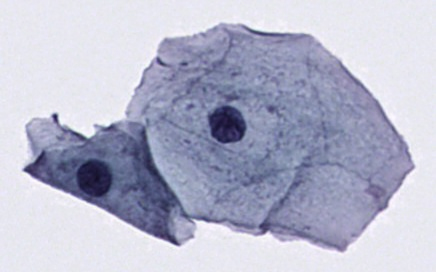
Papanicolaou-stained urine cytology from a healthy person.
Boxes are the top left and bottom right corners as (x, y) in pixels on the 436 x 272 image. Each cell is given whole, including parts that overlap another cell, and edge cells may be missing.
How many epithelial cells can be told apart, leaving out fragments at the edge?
2 superficial squamous cells.
- (125, 24), (414, 252): superficial squamous cell
- (24, 118), (196, 246): superficial squamous cell